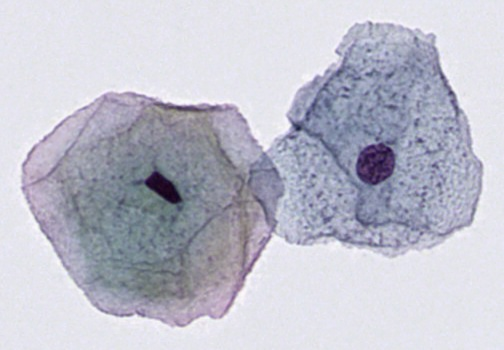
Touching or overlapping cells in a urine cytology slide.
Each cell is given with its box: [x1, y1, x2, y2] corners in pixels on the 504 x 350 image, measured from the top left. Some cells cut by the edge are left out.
- [250, 23, 484, 257]: superficial squamous cell
- [22, 91, 284, 327]: superficial squamous cell
Cells identified: 2 superficial squamous cells.